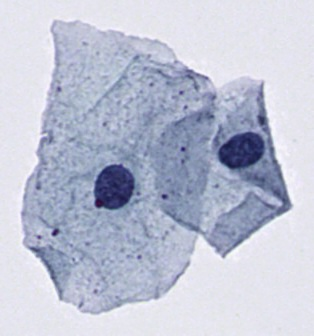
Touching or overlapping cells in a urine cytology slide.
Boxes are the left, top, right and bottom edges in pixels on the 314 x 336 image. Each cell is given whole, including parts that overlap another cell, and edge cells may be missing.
Superficial squamous cells: left=149, top=76, right=291, bottom=256; left=21, top=20, right=217, bottom=314
In this view: 2 superficial squamous cells.